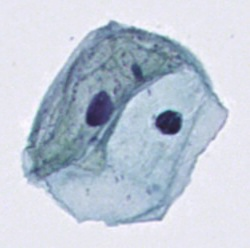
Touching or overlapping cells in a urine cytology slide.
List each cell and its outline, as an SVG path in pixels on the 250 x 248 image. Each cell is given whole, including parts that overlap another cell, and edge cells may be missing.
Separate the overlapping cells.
2 superficial squamous cells.
Superficial squamous epithelial cell at d="M204 63L198 56L167 37L117 22H108L95 29L75 46L58 70L42 107L27 131L19 165L23 179L28 186L38 190L45 188L60 171L68 167H86L97 175L107 172L112 130L127 103L155 83L179 71L198 73L207 83H211Z"
Superficial squamous epithelial cell at d="M113 35L89 43L77 55L62 86L52 120L33 155V175L44 193L74 222H107L126 228L152 225L162 221L170 206L189 184L200 155L221 132L231 111L195 69L172 60L137 36Z"